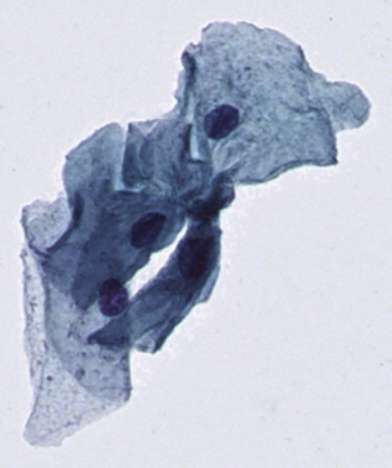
Urine cytology, liquid-based preparation, Papanicolaou stain.
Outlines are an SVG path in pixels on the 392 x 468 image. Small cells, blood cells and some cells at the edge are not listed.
1. Superficial squamous epithelial cell: d="M368 98L353 84H331L311 71L307 66L302 48L281 33L257 28L248 22H216L204 28L199 44L189 45L182 52V73L178 78L176 108L160 119L135 122L129 126L126 164L131 174L155 186L192 218L196 207L206 198H212L216 210L224 208L232 199L234 188L238 184L269 182L280 174L301 166H333L338 158L334 135L338 130L357 128L368 120Z"
2. Superficial squamous epithelial cell: d="M179 113L172 114L167 122L114 121L96 129L65 153L62 178L69 216L63 237L46 257L45 274L49 282L64 293L74 308H82L92 303L106 281L131 274L158 246L171 238L179 237L185 223L205 197L213 168L210 163L197 158L192 129Z"
3. Superficial squamous epithelial cell: d="M216 218L197 220L190 225L164 268L139 289L121 314L118 313L121 301L120 286L124 282L122 274L97 264L92 255L91 244L79 254L66 278V288L72 297L78 299L91 292L95 293L102 308L115 316L104 330L102 340L112 344H123L146 354H154L161 349L178 322L198 302L208 298L220 274L222 248L220 227Z"
4. Superficial squamous epithelial cell: d="M67 193L50 202L36 200L22 211V227L26 236L22 249L26 319L24 349L30 362V378L34 392L32 412L24 428V438L33 446L62 444L68 436L86 424L121 407L132 394L130 354L134 346V325L130 316L129 283L133 275L145 266L150 256V250L140 236L143 224L86 207Z"
In this view: 4 superficial squamous cells.